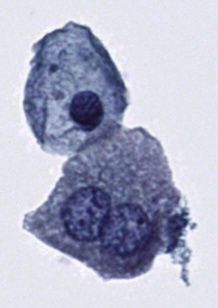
Papanicolaou-stained urine cytology from a healthy person.
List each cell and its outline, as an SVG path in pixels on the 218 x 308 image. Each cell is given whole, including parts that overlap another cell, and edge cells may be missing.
Superficial squamous epithelial cell at d="M77 22H68L35 43L32 65L25 78V121L37 144L47 153L54 155L88 154L114 138L122 129L124 112L130 103L125 80L101 39L93 30Z"
Superficial squamous epithelial cell at d="M106 126L92 135L81 150L67 159L60 180L44 203L23 218V226L45 243L91 267L102 278H134L145 274L160 252H170L174 245L182 241L191 224V216L181 192L173 182L167 156L159 141L145 128Z"
In this view: 2 superficial squamous cells.